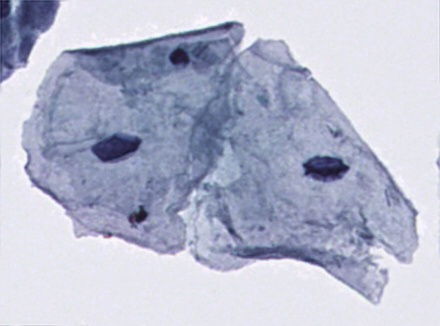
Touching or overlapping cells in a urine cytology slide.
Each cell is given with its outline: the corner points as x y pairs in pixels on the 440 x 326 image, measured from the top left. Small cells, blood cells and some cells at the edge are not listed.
1. Superficial squamous epithelial cell: [243 26 234 21 150 41 112 45 102 49 74 49 64 51 53 62 40 83 33 113 22 129 22 146 28 154 26 173 37 188 61 204 74 224 77 237 114 237 164 255 173 255 185 247 186 227 180 213 190 200 192 191 209 176 221 157 224 131 230 119 234 61 244 38]
2. Superficial squamous epithelial cell: [258 39 235 57 222 89 199 111 190 131 188 161 178 182 180 204 184 208 184 224 188 233 188 251 196 261 216 271 234 271 248 263 272 259 296 259 320 265 329 274 362 293 369 302 378 303 388 280 388 271 380 261 378 252 385 251 400 263 412 261 418 247 416 207 394 182 388 169 361 140 323 86 306 67 297 64 288 46 280 39]
Cells identified: 2 superficial squamous cells.